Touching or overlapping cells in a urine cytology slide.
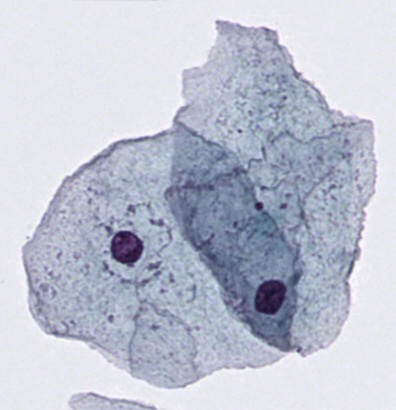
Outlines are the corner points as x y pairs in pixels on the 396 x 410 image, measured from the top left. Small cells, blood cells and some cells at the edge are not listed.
Superficial squamous cell at [219 21 218 37 208 61 200 67 186 69 182 75 184 104 176 111 170 129 170 183 164 200 182 237 196 249 202 263 212 273 230 314 254 335 282 353 312 355 333 344 350 313 350 275 360 257 366 206 376 187 376 161 372 151 373 126 368 119 345 115 331 109 322 93 297 72 291 55 280 45 274 30 268 27 242 27 230 21]
Superficial squamous cell at [184 123 174 123 169 130 148 137 116 141 66 177 22 252 28 281 30 311 42 330 55 337 85 342 113 365 126 370 135 378 166 389 180 389 191 385 218 369 264 367 278 361 283 353 292 352 292 320 296 310 294 290 301 273 300 253 295 243 285 233 278 219 263 205 247 171 226 147 210 141]
Cells identified: 2 superficial squamous cells.